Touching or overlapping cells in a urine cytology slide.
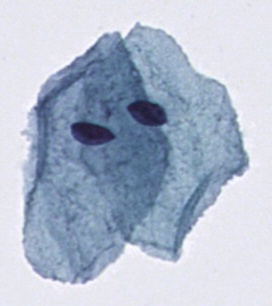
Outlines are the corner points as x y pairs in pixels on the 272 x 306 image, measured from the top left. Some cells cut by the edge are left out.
- [137 25 130 29 125 38 101 38 85 55 72 133 80 147 81 163 102 191 110 209 112 223 124 241 154 258 175 262 182 255 184 238 193 224 212 205 224 185 247 170 250 161 242 145 235 109 222 83 196 72 180 45 168 33 154 27]: superficial squamous cell
- [114 31 102 35 87 52 54 73 42 85 24 133 30 141 30 153 24 161 22 246 24 254 38 275 53 281 86 283 117 260 135 231 153 210 166 174 170 143 164 131 162 112 148 97 144 80 124 45 124 39]: superficial squamous cell
In this view: 2 superficial squamous cells.